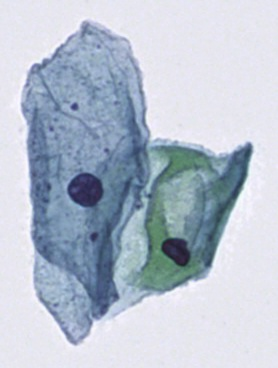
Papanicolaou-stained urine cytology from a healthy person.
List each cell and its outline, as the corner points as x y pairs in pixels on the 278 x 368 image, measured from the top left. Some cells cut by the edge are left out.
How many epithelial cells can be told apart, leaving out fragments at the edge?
Cells identified: 2 superficial squamous cells.
- [91 20 84 22 55 54 30 67 21 95 21 112 29 124 27 153 33 206 31 240 37 253 33 281 37 297 73 344 82 343 92 328 93 320 115 315 121 309 115 280 115 266 121 251 121 231 140 208 151 176 151 163 147 154 151 136 145 123 147 104 143 94 141 69 127 40]: superficial squamous epithelial cell
- [251 145 243 144 233 154 217 154 199 144 157 138 131 140 118 148 107 166 107 176 119 195 121 209 112 221 99 230 89 251 88 263 72 268 86 288 95 317 106 318 115 315 151 294 163 294 197 281 210 272 219 240 247 179 247 168 253 154]: superficial squamous epithelial cell